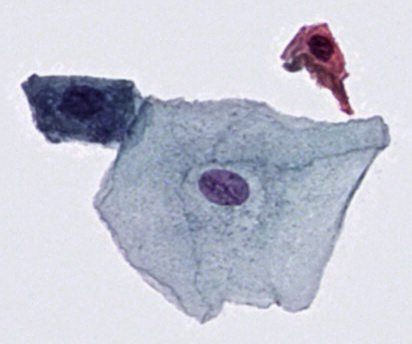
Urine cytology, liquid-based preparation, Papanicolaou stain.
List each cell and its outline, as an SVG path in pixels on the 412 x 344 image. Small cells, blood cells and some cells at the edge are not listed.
Superficial squamous epithelial cell at d="M301 28L283 53L285 70L288 73H296L304 68L311 69L315 83L336 98L341 111L347 115L354 114L344 86L349 77V66L330 26L309 25Z"
Superficial squamous epithelial cell at d="M20 84L33 124L43 136V148L90 142L120 154H127L142 143L147 127H155L152 106L144 102L133 81L129 79L47 77L39 74Z"
Superficial squamous epithelial cell at d="M145 98L136 122L118 148V154L103 175L92 199L94 210L110 230L111 237L127 262L139 272L148 286L198 322L214 320L226 302L262 309L275 304L290 312H302L308 308L318 294L322 272L342 233L349 202L374 158L389 145L390 134L385 121L379 116L346 122H318L306 116L282 114L265 102L248 98H227L212 102H190L181 98L162 100L156 96Z"
3 superficial squamous cells.